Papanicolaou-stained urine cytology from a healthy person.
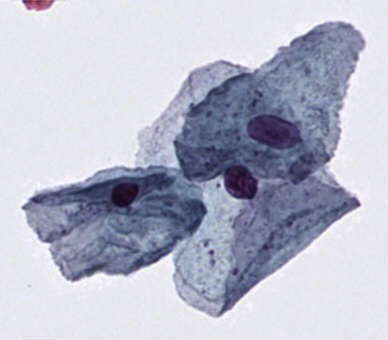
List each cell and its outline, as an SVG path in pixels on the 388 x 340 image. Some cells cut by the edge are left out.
- d="M363 35L345 22H324L279 49L256 71L240 74L213 90L188 112L182 132L176 140V162L182 172L196 182H209L230 168L246 169L259 178L284 176L300 180L328 164L340 140V114L348 93V82L355 72L358 57L366 46Z": superficial squamous epithelial cell
- d="M243 64L223 60L211 62L193 74L176 99L145 125L134 143L135 163L142 172L175 182H201L223 174L233 164L252 137L264 106Z": superficial squamous epithelial cell
- d="M355 195L344 190L328 170L309 160L289 162L265 148H253L245 155L228 158L219 149L198 152V164L210 174L202 180H196L182 172V178L198 191V197L196 199H176L168 216L178 242L174 248V286L178 296L188 306L210 317L218 318L224 315L252 286L294 258L330 224L359 208L360 202Z": superficial squamous epithelial cell
- d="M197 186L175 168L115 166L100 170L77 184H65L38 191L25 203L24 212L35 234L42 242L50 245L52 258L64 277L70 280H83L92 274L126 276L171 253L179 240L196 229L204 214V202Z": superficial squamous epithelial cell
In this view: 4 superficial squamous cells.